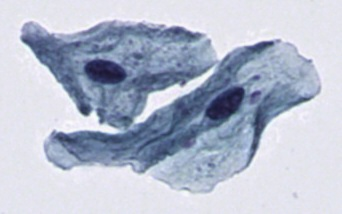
Touching or overlapping cells in a urine cytology slide.
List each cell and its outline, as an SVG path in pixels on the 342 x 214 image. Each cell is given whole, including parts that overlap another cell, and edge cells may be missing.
1. Superficial squamous cell: d="M21 28L22 41L29 45L40 62L51 69L75 101L77 109L85 115L95 113L102 122L118 129L129 127L141 115L151 92L163 91L197 79L208 72L217 61L211 39L207 35L176 25L103 21L76 33H49L36 23H25Z"
2. Superficial squamous cell: d="M320 73L314 60L306 59L300 54L298 46L291 42L274 39L239 47L223 57L208 80L145 122L129 124L119 133L64 134L53 129L45 139V155L53 166L64 172L79 167L134 169L136 174L145 173L173 189L209 195L218 185L254 164L263 135L273 120L309 103L322 93Z"
2 superficial squamous cells.